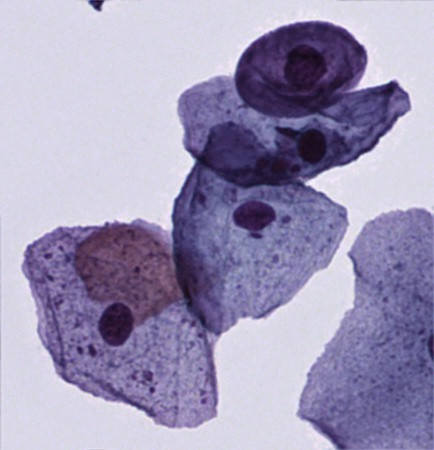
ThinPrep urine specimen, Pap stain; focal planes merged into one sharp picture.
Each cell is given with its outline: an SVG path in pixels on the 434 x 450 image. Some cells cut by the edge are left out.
1. Superficial squamous cell: d="M367 53L347 29L331 22L291 23L263 34L250 44L237 64L235 83L248 103L266 113L307 115L327 107L358 85L367 65Z"
2. Superficial squamous cell: d="M177 112L183 125V146L194 156L199 166L236 187H254L258 184L283 185L293 181H305L323 171L350 164L373 149L387 135L395 121L410 110L411 101L405 89L395 81L358 91L327 83L304 89L274 81L256 71L239 69L231 77L215 76L189 88L179 97Z"
3. Superficial squamous cell: d="M231 129L198 159L173 205L175 275L185 293L187 307L192 316L216 333L229 330L243 317L261 319L289 301L310 276L328 265L341 243L349 222L343 206L301 183L290 173L282 158L276 155H263L242 147L236 140L235 131Z"
4. Superficial squamous cell: d="M33 242L27 248L21 266L31 285L36 303L39 338L52 356L56 373L60 378L95 397L129 403L165 427H197L216 415L219 387L213 353L218 336L229 329L233 322L222 307L218 280L195 247L175 241L162 227L143 219H136L131 223L112 221L99 227H60Z"
Cells identified: 4 superficial squamous cells.